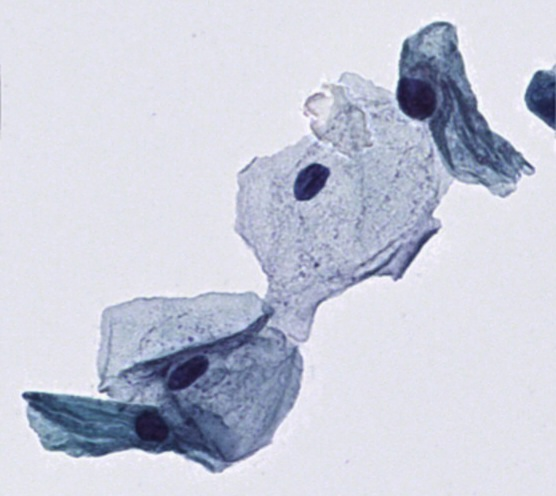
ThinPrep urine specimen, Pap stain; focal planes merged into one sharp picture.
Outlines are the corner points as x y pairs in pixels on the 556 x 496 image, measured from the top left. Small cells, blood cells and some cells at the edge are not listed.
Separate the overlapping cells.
3 superficial squamous cells.
Superficial squamous cell at [428 24 408 39 402 47 396 87 398 106 412 119 428 122 436 150 450 174 465 184 484 186 491 193 505 198 514 192 520 178 535 174 536 168 508 141 492 132 480 114 478 101 466 78 464 64 458 52 456 28 444 20]
Superficial squamous cell at [353 72 344 73 331 87 330 111 324 119 312 122 308 138 278 154 256 158 238 174 234 230 256 254 270 280 266 296 268 320 298 344 307 340 312 330 314 312 322 300 336 296 372 276 388 276 395 280 404 274 426 240 439 228 434 210 452 184 452 173 436 144 433 129 412 122 388 91]
Superficial squamous cell at [302 355 290 336 273 324 270 311 261 297 250 292 201 294 191 298 138 298 111 306 102 316 96 367 100 392 108 398 108 402 97 398 31 392 24 398 28 409 28 421 47 450 67 452 79 458 130 448 154 454 178 452 218 474 228 464 250 457 272 442 274 433 298 398 304 370]